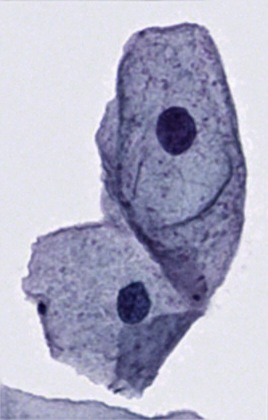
Touching or overlapping cells in a urine cytology slide.
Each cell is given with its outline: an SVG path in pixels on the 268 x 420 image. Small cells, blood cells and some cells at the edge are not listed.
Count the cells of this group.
In this view: 2 superficial squamous cells.
1. Superficial squamous epithelial cell: d="M150 27L139 30L126 40L118 66L116 97L105 107L96 133V147L102 160V212L108 221L122 222L130 228L140 244L157 261L164 276L177 289L189 294L210 296L228 274L244 225L248 172L240 142L238 117L222 58L205 27L190 22L165 28Z"
2. Superficial squamous epithelial cell: d="M48 232L32 245L28 272L22 280V291L39 312L51 356L54 360L73 367L88 380L106 387L115 396L138 398L153 382L182 336L207 310L215 282L205 273L195 250L187 241L163 232L136 228L122 218L84 222Z"